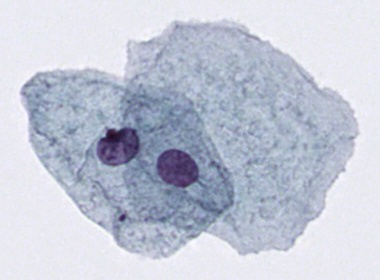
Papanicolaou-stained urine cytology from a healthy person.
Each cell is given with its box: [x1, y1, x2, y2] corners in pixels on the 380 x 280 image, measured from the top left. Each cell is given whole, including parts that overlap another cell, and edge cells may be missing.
Superficial squamous epithelial cell at [121, 21, 358, 255]
Superficial squamous epithelial cell at [20, 68, 234, 260]
2 superficial squamous cells.